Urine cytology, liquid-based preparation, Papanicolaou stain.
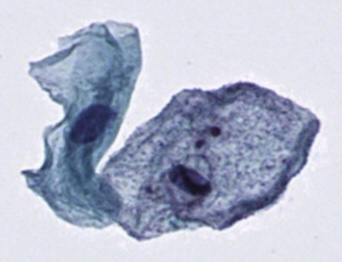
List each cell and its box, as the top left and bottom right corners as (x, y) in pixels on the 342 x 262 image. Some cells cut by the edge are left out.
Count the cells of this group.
In this view: 2 superficial squamous cells.
- (23, 21), (143, 229): superficial squamous epithelial cell
- (89, 81), (319, 241): superficial squamous epithelial cell